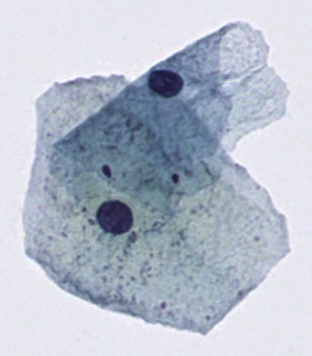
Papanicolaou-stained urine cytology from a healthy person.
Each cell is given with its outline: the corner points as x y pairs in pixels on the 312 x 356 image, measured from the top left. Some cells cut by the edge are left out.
- [262 36 251 25 235 22 199 41 187 44 147 70 97 115 78 124 54 144 50 151 49 168 58 185 70 196 81 200 120 197 156 216 170 211 181 199 213 187 224 174 229 156 242 139 255 129 281 120 286 110 288 85 269 67 268 47]: superficial squamous epithelial cell
- [53 82 40 94 35 103 35 153 21 206 23 241 27 256 47 272 57 287 80 297 86 303 124 315 135 315 151 325 165 325 178 331 187 330 201 336 207 335 233 304 261 284 289 255 290 239 286 215 277 212 270 194 251 177 218 136 171 93 161 91 152 83 131 84 122 75 73 76]: superficial squamous epithelial cell
2 superficial squamous cells.